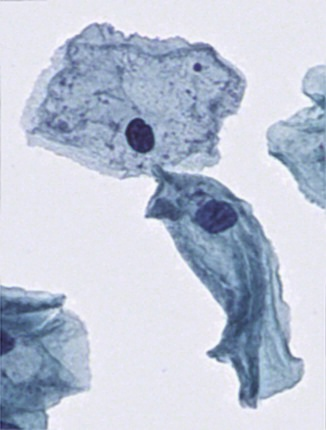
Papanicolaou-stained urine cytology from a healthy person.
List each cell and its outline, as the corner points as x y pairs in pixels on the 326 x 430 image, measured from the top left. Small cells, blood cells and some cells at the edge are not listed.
- [23 107 21 126 29 147 52 151 109 177 152 177 158 184 165 185 175 175 199 173 219 163 217 145 222 124 240 107 247 84 243 73 225 61 211 45 190 43 181 37 150 39 141 35 124 35 110 23 93 23 54 52 48 67 39 73 34 91]: superficial squamous epithelial cell
- [162 173 157 177 159 185 145 205 145 213 149 218 159 219 164 223 186 264 225 311 227 321 223 337 207 356 232 365 239 378 240 406 255 409 259 402 269 396 296 386 305 374 305 363 293 355 291 349 291 307 283 296 279 258 246 200 238 198 211 177 176 171]: superficial squamous epithelial cell
- [5 287 1 291 1 425 5 429 41 429 48 423 47 411 64 397 89 389 89 337 82 320 63 307 65 299 62 296]: superficial squamous epithelial cell
Cells identified: 3 superficial squamous cells.